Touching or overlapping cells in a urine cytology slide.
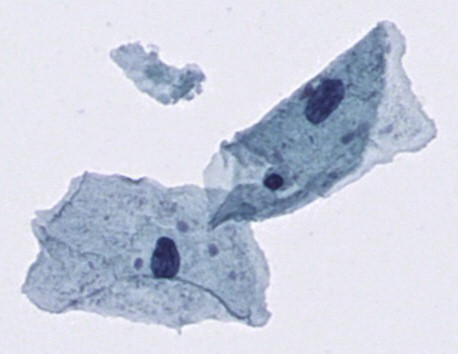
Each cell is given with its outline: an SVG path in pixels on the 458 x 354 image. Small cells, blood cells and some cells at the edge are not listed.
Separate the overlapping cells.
Cells identified: 2 superficial squamous cells.
Superficial squamous cell at d="M395 23H379L358 44L332 60L290 97L277 103L255 125L241 130L222 144L203 173L205 193L212 203L216 221L241 219L255 222L291 213L315 199L331 196L375 166L389 162L397 154L421 150L433 140L437 127L425 115L405 75V41Z"
Superficial squamous cell at d="M31 221V228L41 248L27 273L23 291L33 303L48 313L91 311L106 317H121L137 323H155L177 329L209 319L262 327L271 317L265 299V291L271 279L269 265L251 233L248 221L236 203L219 191L195 185H178L167 189L148 177L131 179L121 175L86 173L71 181L66 195L53 209L38 212Z"